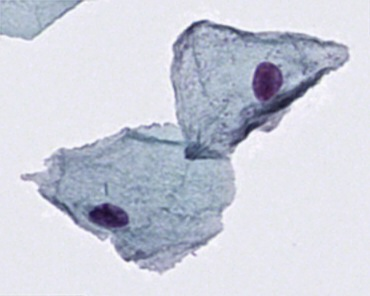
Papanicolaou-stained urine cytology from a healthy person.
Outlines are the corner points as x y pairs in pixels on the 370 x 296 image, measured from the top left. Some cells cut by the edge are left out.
- [189 152 194 156 229 158 249 132 273 130 296 99 301 98 322 77 342 67 349 56 348 48 338 42 327 42 296 32 245 32 209 20 197 20 185 28 174 42 171 63 175 116 187 138]: superficial squamous cell
- [29 176 37 184 42 197 66 213 73 222 97 238 110 238 122 259 152 272 171 270 184 257 215 238 223 228 223 210 235 198 235 172 229 154 209 144 190 139 171 122 125 128 81 148 61 148 49 156 42 171]: superficial squamous cell
Cells identified: 2 superficial squamous cells.